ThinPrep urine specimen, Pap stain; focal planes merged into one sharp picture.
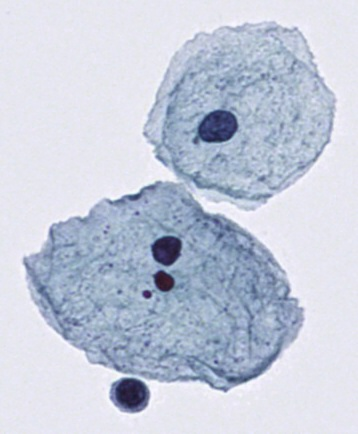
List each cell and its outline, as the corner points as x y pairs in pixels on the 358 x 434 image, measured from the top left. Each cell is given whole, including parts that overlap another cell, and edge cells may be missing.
- [272 21 221 27 209 33 197 33 173 56 157 93 155 107 143 129 143 135 153 145 156 157 173 171 181 183 209 198 232 203 243 211 259 209 269 198 303 177 319 159 333 129 336 99 322 82 301 31]: superficial squamous cell
- [23 259 33 301 49 325 63 339 82 350 91 363 105 365 120 373 135 375 147 381 200 381 219 391 227 391 267 371 295 340 305 319 301 303 291 293 287 275 269 249 225 216 207 215 185 186 173 181 145 185 140 191 119 199 103 199 87 217 75 217 56 223 49 229 43 249]: superficial squamous cell
2 superficial squamous cells.